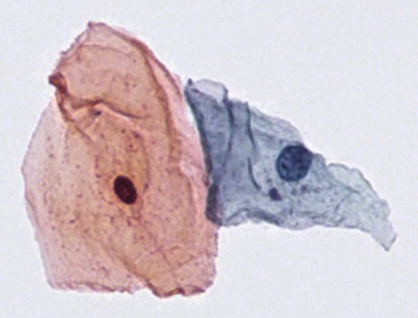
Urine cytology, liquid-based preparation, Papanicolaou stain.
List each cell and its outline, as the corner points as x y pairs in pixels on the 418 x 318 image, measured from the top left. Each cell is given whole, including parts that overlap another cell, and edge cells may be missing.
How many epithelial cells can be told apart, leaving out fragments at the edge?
Cells identified: 2 superficial squamous cells.
1. Superficial squamous cell: [186 83 185 97 197 124 211 180 207 213 217 227 233 227 242 223 269 223 287 229 307 229 318 225 359 229 375 238 381 247 392 248 395 232 389 223 389 208 359 169 340 163 329 163 319 153 305 147 301 135 293 125 284 119 266 115 247 102 232 99 222 83 208 79]
2. Superficial squamous cell: [96 21 61 55 49 78 55 91 54 99 41 113 41 119 33 131 21 164 21 175 25 182 25 206 41 249 45 277 48 283 59 291 139 293 145 289 160 299 195 297 206 292 213 285 217 275 215 259 219 251 217 227 221 223 221 197 213 179 211 153 198 122 189 110 189 99 180 80 143 41 125 30]